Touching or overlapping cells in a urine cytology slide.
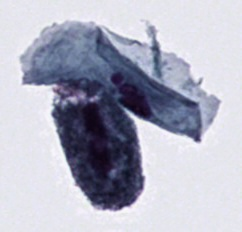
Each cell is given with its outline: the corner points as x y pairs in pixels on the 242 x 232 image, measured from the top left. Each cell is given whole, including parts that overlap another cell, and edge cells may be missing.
1. Superficial squamous cell: [21 57 21 79 27 86 53 86 59 94 79 98 107 98 123 106 139 120 154 123 164 130 189 136 194 140 202 139 217 116 219 101 216 97 207 94 191 76 191 70 177 54 163 52 156 40 137 42 109 33 93 22 73 20 47 27]
2. Superficial squamous cell: [56 87 53 120 65 158 78 187 98 210 122 210 131 205 145 188 145 172 135 122 111 96 86 94 71 84]
2 superficial squamous cells.